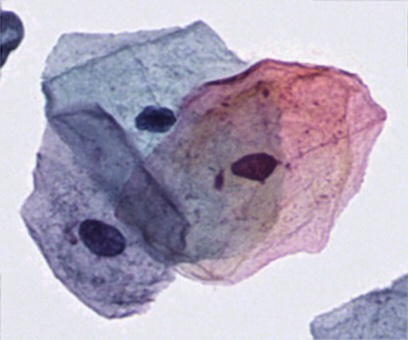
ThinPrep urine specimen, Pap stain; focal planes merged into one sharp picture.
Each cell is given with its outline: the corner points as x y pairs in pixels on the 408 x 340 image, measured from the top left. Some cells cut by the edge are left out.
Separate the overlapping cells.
Cells identified: 3 superficial squamous cells.
1. Superficial squamous epithelial cell: [60 38 51 49 42 77 41 107 44 116 68 152 76 174 96 200 141 235 153 253 172 261 215 261 256 246 277 219 277 204 280 200 286 159 278 120 278 103 266 87 261 68 232 51 220 40 211 25 200 20 146 30 79 34]
2. Superficial squamous epithelial cell: [359 77 332 66 261 60 241 74 202 85 182 100 176 120 169 131 154 142 138 166 124 176 103 182 116 193 116 213 119 220 140 240 150 256 174 267 181 277 210 286 233 286 282 256 299 252 318 254 326 248 340 212 363 183 370 151 386 123 386 111 373 101]
3. Superficial squamous epithelial cell: [58 110 49 115 46 134 38 150 34 166 34 192 26 198 20 212 24 224 55 277 89 309 110 320 146 314 154 299 171 284 176 274 174 270 190 256 189 222 168 190 142 166 140 152 126 130 107 113 93 104]